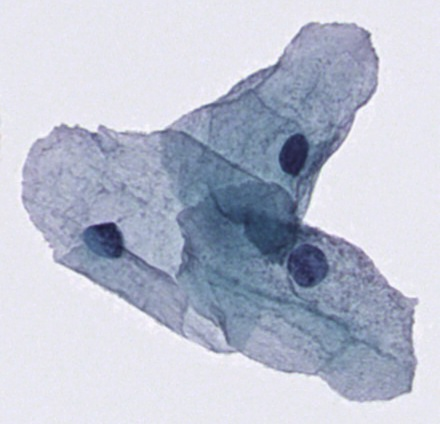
Touching or overlapping cells in a urine cytology slide.
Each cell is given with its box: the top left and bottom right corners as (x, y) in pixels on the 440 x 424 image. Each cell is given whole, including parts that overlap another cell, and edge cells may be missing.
Superficial squamous epithelial cell at (158, 22), (378, 262)
Superficial squamous epithelial cell at (22, 126), (300, 354)
Superficial squamous epithelial cell at (178, 178), (418, 402)
Cells identified: 3 superficial squamous cells.